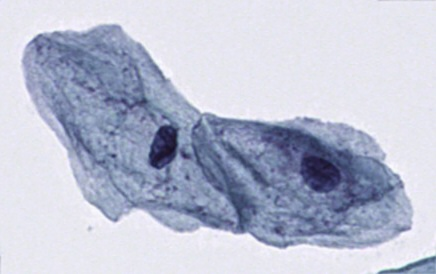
Papanicolaou-stained urine cytology from a healthy person.
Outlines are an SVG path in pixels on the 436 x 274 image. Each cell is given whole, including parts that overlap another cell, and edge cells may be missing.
1. Superficial squamous epithelial cell: d="M26 45L22 56L26 89L43 120L67 149L74 177L84 197L109 220L120 221L130 211L141 209L157 218L162 225L182 233H190L202 227L232 233L248 231L258 212V201L240 163L221 141L213 117L200 114L194 105L186 101L163 76L143 46L125 34L121 27L106 23L96 25L88 31L43 33Z"
2. Superficial squamous epithelial cell: d="M202 116L194 136L200 165L209 180L228 197L246 231L262 243L273 247L314 245L332 249H361L385 243L411 227L412 205L406 197L402 179L386 167L384 153L378 143L360 130L344 123H323L310 117L264 123L224 119L218 115Z"
2 superficial squamous cells.